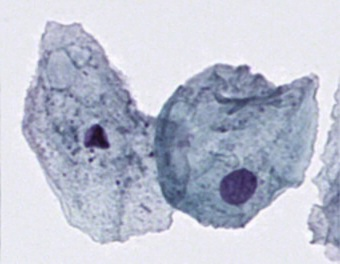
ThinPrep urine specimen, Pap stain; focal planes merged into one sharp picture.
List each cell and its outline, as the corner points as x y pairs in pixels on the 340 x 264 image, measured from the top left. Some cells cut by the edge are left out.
1. Superficial squamous cell: [316 74 277 86 262 75 252 72 248 66 216 64 185 81 172 94 156 118 156 170 160 192 168 204 208 228 239 230 270 206 284 190 300 186 306 178 307 166 313 156 318 125 316 90 320 80]
2. Superficial squamous cell: [49 22 40 39 40 54 34 78 24 101 22 132 38 158 50 188 59 198 68 224 86 232 98 244 124 242 132 236 148 232 165 232 174 222 174 210 186 195 190 179 186 126 178 120 154 118 142 111 130 93 126 76 111 65 104 48 82 26]
Cells identified: 2 superficial squamous cells.